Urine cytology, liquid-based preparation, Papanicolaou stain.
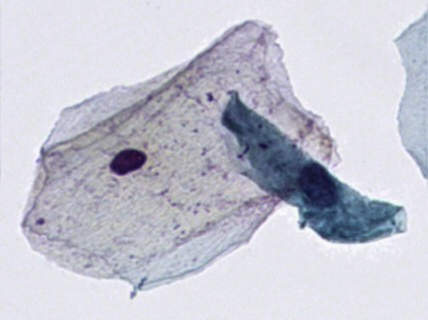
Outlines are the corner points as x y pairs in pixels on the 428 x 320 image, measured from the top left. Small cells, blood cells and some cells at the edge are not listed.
- [259 36 256 42 260 49 259 58 254 65 237 73 220 109 220 121 237 140 249 176 264 192 296 206 300 222 329 242 365 244 403 234 408 228 408 221 400 206 370 200 356 194 330 171 331 166 337 163 338 152 326 124 319 115 305 109 292 94 282 64 282 52 274 41 274 33 269 31]: superficial squamous epithelial cell
- [273 29 256 20 242 22 225 31 212 46 176 70 170 70 136 86 112 88 104 94 65 108 40 150 36 177 22 220 22 232 32 248 56 265 74 273 104 280 118 278 126 280 137 290 153 290 196 275 220 257 247 243 280 202 295 203 300 196 300 170 306 162 306 152 296 138 280 124 248 104 241 93 245 86 262 83 288 114 296 114 302 109 292 93 284 67 282 48]: superficial squamous epithelial cell
2 superficial squamous cells.